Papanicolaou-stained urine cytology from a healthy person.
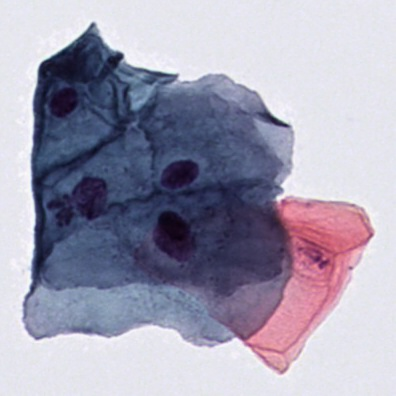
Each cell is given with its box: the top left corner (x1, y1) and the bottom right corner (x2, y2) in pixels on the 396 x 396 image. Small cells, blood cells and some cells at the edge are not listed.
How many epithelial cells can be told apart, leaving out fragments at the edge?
4 superficial squamous cells.
1. Superficial squamous cell: x1=31, y1=23, x2=175, y2=189
2. Superficial squamous cell: x1=140, y1=74, x2=295, y2=296
3. Superficial squamous cell: x1=35, y1=119, x2=200, y2=290
4. Superficial squamous cell: x1=24, y1=188, x2=292, y2=347